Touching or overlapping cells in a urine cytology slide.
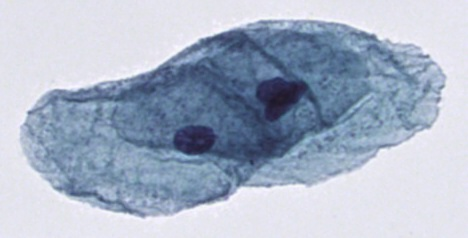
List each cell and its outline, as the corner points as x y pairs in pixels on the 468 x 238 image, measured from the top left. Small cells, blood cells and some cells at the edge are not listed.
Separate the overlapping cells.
Cells identified: 3 superficial squamous cells.
Superficial squamous epithelial cell at [368 67 356 51 332 36 315 32 251 30 223 46 216 54 157 75 124 93 118 103 119 133 135 145 154 149 186 150 207 156 240 157 250 160 272 159 331 124 343 111 365 96 369 88]
Superficial squamous epithelial cell at [114 112 117 129 132 143 159 153 176 153 185 157 212 157 224 166 240 186 317 185 326 179 359 169 380 149 394 147 432 126 438 117 446 78 437 64 412 43 390 43 372 33 328 21 257 21 214 37 200 39 157 70 122 81]
Superficial squamous epithelial cell at [274 139 262 111 244 89 227 78 214 64 205 60 193 61 181 55 156 71 130 79 108 81 76 91 48 91 31 109 20 131 20 144 31 166 55 190 92 207 139 217 165 217 198 205 225 201 243 183 251 164 272 149]